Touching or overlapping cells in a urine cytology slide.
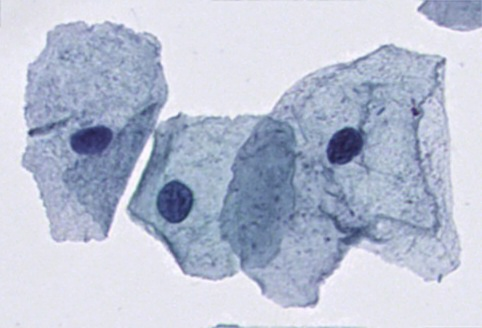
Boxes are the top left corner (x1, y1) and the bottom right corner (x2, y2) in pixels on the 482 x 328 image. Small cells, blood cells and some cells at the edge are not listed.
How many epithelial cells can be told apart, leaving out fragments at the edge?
3 superficial squamous cells.
Superficial squamous cells: x1=21, y1=22, x2=169, y2=242; x1=125, y1=114, x2=297, y2=280; x1=221, y1=44, x2=461, y2=308